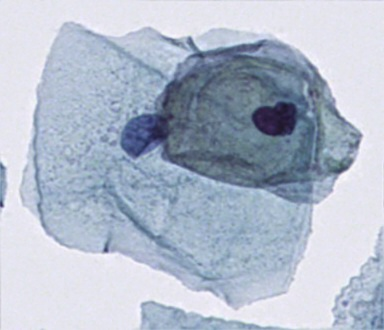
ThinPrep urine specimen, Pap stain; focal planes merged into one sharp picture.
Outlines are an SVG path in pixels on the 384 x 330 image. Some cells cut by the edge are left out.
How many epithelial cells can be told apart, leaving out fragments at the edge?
In this view: 2 superficial squamous cells.
- d="M182 63L174 79L164 88L158 103L164 127L162 151L170 163L220 183L245 189H266L293 203L316 205L329 196L338 175L355 161L362 140L361 132L336 111L329 87L313 64L294 47L274 37H262L226 49L198 53Z": superficial squamous epithelial cell
- d="M64 25L54 39L36 90L34 135L20 185L22 202L38 217L49 236L64 247L88 253L127 255L170 273L190 290L218 295L233 309L287 292L292 285L296 268L304 257L306 243L312 231V209L315 204L310 187L300 172L314 142V121L302 100L271 80L253 60L229 51L200 53L193 41L187 37H164L151 27H144L121 37H104L78 23Z": superficial squamous epithelial cell